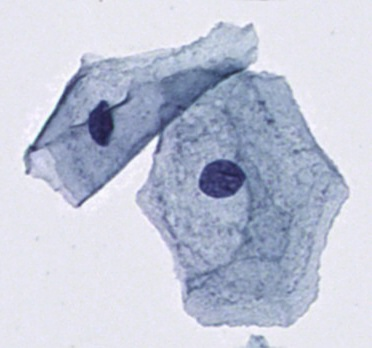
Papanicolaou-stained urine cytology from a healthy person.
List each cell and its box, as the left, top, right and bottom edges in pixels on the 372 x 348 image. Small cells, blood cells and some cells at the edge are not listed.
- left=23, top=22, right=258, bottom=208: superficial squamous epithelial cell
- left=136, top=62, right=350, bottom=328: superficial squamous epithelial cell
2 superficial squamous cells.